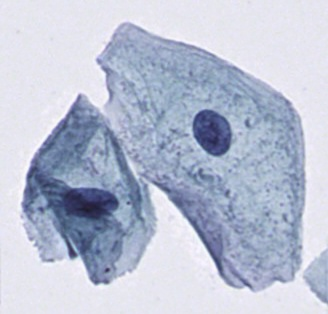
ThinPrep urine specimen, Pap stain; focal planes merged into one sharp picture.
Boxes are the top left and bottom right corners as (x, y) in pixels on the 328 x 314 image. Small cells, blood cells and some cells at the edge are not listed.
Superficial squamous epithelial cell at (96, 23), (306, 291)
Superficial squamous epithelial cell at (22, 95), (158, 285)
Cells identified: 2 superficial squamous cells.